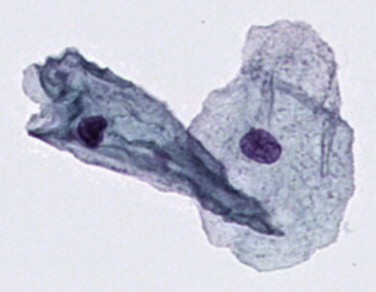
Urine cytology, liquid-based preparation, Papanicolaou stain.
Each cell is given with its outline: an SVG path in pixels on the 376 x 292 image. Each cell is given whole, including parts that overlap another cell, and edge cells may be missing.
Superficial squamous cell at d="M40 67V110L30 117L26 126V132L32 137L70 153L84 164L142 179L161 192L182 194L200 201L227 186L226 174L215 157L189 135L164 102L138 85L88 61L76 48H66L62 54L48 59Z"
Superficial squamous cell at d="M301 20H280L267 26L251 27L242 50V68L231 83L208 94L201 113L186 131V138L178 154L182 170L190 182V193L202 210V226L207 239L216 246L230 248L239 261L262 272L302 264L319 248L334 243L340 233L347 202L356 189L352 153L354 132L352 126L340 118L342 99L338 88L335 54L313 28Z"
2 superficial squamous cells.